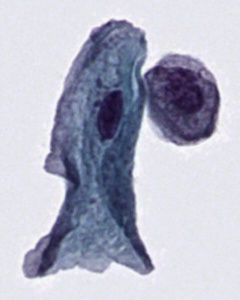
ThinPrep urine specimen, Pap stain; focal planes merged into one sharp picture.
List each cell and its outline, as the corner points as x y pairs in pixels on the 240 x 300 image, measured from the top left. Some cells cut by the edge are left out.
- [168 54 156 62 142 79 150 126 167 142 181 146 196 146 211 137 218 127 220 93 216 78 195 57]: superficial squamous epithelial cell
- [130 22 112 20 93 29 64 81 50 135 50 154 44 162 44 168 63 177 68 184 68 190 53 228 24 260 24 272 30 278 47 276 68 268 84 268 99 274 112 264 124 264 142 274 149 274 154 270 154 264 136 228 134 153 146 107 146 85 140 71 148 55 148 44 143 31]: superficial squamous epithelial cell
Cells identified: 2 superficial squamous cells.